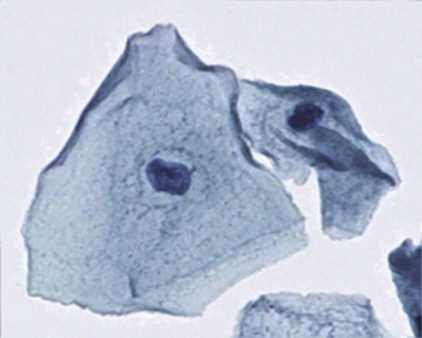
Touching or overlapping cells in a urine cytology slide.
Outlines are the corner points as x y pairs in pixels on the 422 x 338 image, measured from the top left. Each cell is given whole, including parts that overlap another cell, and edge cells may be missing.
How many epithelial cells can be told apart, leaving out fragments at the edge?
2 superficial squamous cells.
1. Superficial squamous cell: [238 81 231 105 237 129 243 140 253 151 266 157 271 163 274 174 283 180 301 185 309 179 312 172 316 175 321 229 327 237 346 241 362 234 382 196 401 182 387 149 365 137 349 103 329 90 307 85 282 87 252 79]
2. Superficial squamous cell: [171 23 159 23 145 33 134 33 129 37 122 55 80 115 67 145 38 178 35 199 27 211 21 229 29 255 27 291 31 296 61 305 79 306 97 315 128 315 137 311 153 311 177 317 199 317 215 297 245 276 267 265 273 265 308 245 305 219 293 203 289 191 274 174 257 163 251 154 249 141 237 113 238 77 231 67 207 65 187 47]